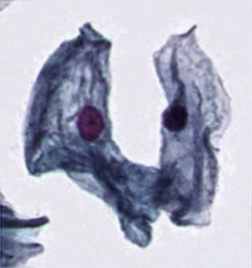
Touching or overlapping cells in a urine cytology slide.
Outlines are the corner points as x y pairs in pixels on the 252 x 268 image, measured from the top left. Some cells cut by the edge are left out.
1. Superficial squamous epithelial cell: [190 28 170 37 152 58 168 99 168 105 162 113 160 178 156 195 160 206 173 223 178 226 204 228 212 221 212 204 220 176 218 153 222 138 230 126 232 107 215 66 202 52 196 32]
2. Superficial squamous epithelial cell: [84 24 76 37 52 52 32 87 22 127 26 170 33 176 55 170 68 175 80 188 108 202 118 215 120 226 129 240 141 248 148 248 152 242 152 226 160 213 166 210 171 197 170 180 161 170 130 162 116 146 108 110 112 90 112 46 95 27]
Cells identified: 2 superficial squamous cells.